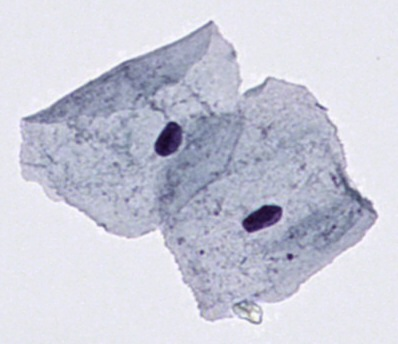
ThinPrep urine specimen, Pap stain; focal planes merged into one sharp picture.
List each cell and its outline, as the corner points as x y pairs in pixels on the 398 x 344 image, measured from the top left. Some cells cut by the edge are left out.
- [235 48 226 41 218 27 210 22 173 44 121 62 43 111 24 117 21 122 19 154 21 175 25 180 38 183 51 199 81 210 111 234 124 238 139 238 159 229 189 198 227 170 233 150 245 129 245 118 239 107 241 72]: superficial squamous epithelial cell
- [300 84 269 78 256 88 247 90 235 109 219 112 195 124 181 150 167 165 161 194 161 231 169 251 175 256 184 282 195 296 200 315 206 320 224 320 229 316 241 316 252 304 269 304 285 300 336 255 355 246 377 219 374 206 353 185 347 173 345 153 337 126 312 93]: superficial squamous epithelial cell
Cells identified: 2 superficial squamous cells.